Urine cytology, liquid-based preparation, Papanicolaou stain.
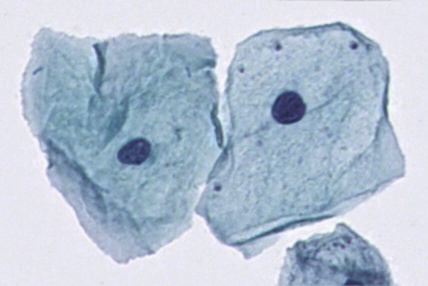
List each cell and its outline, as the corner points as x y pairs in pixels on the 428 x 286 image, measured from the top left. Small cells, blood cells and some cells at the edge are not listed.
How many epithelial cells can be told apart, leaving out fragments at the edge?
In this view: 2 superficial squamous cells.
- [38 32 32 45 32 57 24 70 20 95 26 122 48 157 46 175 49 181 74 207 78 220 92 241 119 263 126 263 136 257 154 255 160 247 189 229 198 193 210 181 226 153 224 127 218 115 220 91 214 73 216 53 210 40 192 33 124 33 110 39 72 37 52 29]: superficial squamous cell
- [350 25 326 23 312 27 266 29 246 38 236 47 222 97 222 151 196 204 196 211 207 222 217 240 248 257 258 248 271 244 278 234 348 213 404 173 404 157 388 119 390 69 380 45]: superficial squamous cell